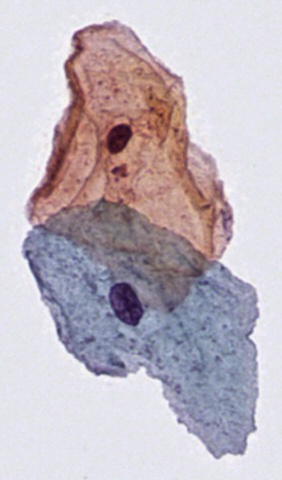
Papanicolaou-stained urine cytology from a healthy person.
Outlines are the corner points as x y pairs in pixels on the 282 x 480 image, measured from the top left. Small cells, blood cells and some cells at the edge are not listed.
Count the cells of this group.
2 superficial squamous cells.
Superficial squamous cell at [86 26 71 37 73 50 63 64 69 88 69 103 55 124 51 152 43 178 27 200 25 216 35 228 41 228 75 244 87 258 110 268 150 300 163 306 175 306 191 282 200 277 211 262 217 262 233 239 233 208 225 196 217 163 209 152 190 138 185 85 179 76 152 55 139 36 124 23 110 20]
Superficial squamous cell at [31 230 24 240 23 256 38 284 41 299 53 316 61 344 91 374 123 378 143 368 152 377 159 379 163 386 165 400 178 421 200 439 215 457 246 451 247 440 255 429 255 407 259 398 257 348 251 340 259 318 254 288 233 275 219 261 211 260 200 253 187 239 149 222 131 206 115 202 67 206 57 210]